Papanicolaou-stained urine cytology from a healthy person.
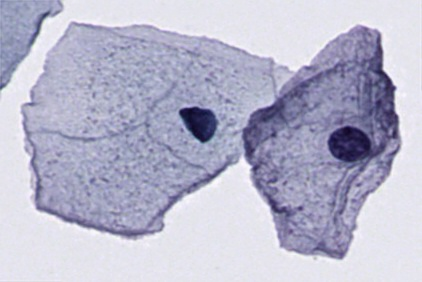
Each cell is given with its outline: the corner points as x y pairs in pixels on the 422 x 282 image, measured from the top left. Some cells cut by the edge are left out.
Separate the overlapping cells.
In this view: 2 superficial squamous cells.
Superficial squamous cell at [33 205 65 223 126 239 142 239 162 229 166 212 176 202 204 187 239 160 249 160 265 141 290 121 298 94 295 75 270 57 251 55 209 37 179 35 151 25 97 27 87 23 71 23 57 45 45 56 43 75 33 85 31 98 21 108 25 129 23 144 31 159 29 174]
Superficial squamous cell at [372 27 358 25 335 37 311 64 291 77 273 105 254 113 243 135 245 160 251 167 251 183 271 209 280 245 291 253 307 257 343 259 351 247 357 217 363 203 386 182 395 156 401 151 403 141 395 111 395 85 383 67 381 33]